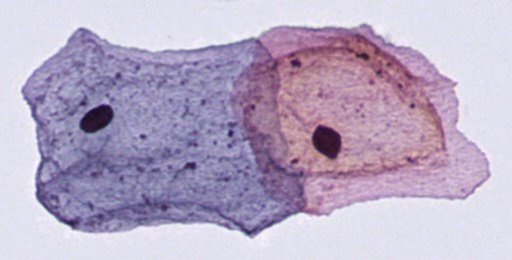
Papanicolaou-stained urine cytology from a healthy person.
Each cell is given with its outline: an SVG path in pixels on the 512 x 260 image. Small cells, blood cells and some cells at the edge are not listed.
- d="M257 39L251 60L233 86L232 101L258 161L266 190L290 211L304 212L311 216H326L338 208L378 198L462 200L490 178V166L485 154L456 126L458 96L455 82L438 72L427 57L412 47L388 43L367 24L352 28L275 26L268 28Z": superficial squamous epithelial cell
- d="M24 84L22 95L30 104L32 117L36 122V139L42 156L36 174V197L45 209L70 228L81 232H122L140 226L209 223L256 236L286 216L302 211L304 182L300 172L290 162L288 144L280 128V70L274 56L258 39L250 38L194 50L150 52L140 48L116 46L82 28L76 30L66 46L47 59Z": superficial squamous epithelial cell
Cells identified: 2 superficial squamous cells.